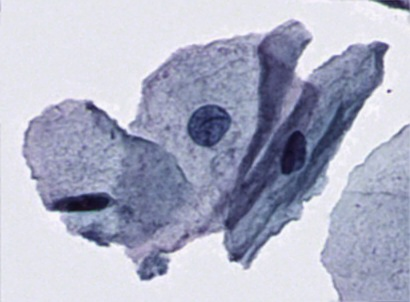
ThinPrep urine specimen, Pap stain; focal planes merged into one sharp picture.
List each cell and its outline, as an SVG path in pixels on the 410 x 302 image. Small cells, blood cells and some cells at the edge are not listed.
1. Superficial squamous epithelial cell: d="M299 21L289 20L267 35L248 33L211 41L205 45L181 47L145 79L141 85V102L130 123L123 147L121 176L115 185V197L121 209L129 246L148 245L163 253H175L197 238L225 230L245 217L269 177L263 164L264 158L281 129L289 123L301 105L306 92V85L296 75L295 67L298 57L311 39V33Z"
2. Superficial squamous epithelial cell: d="M384 42L356 43L325 62L304 81L292 79L287 83V90L295 95L292 111L277 127L266 150L241 171L221 201V219L225 230L223 247L231 263L249 267L266 240L298 219L304 203L324 191L330 163L339 152L362 105L383 80V59L387 53Z"
3. Superficial squamous epithelial cell: d="M37 115L25 132L23 156L35 179L43 204L49 210L63 215L65 225L72 234L91 239L99 245H121L126 249L142 247L159 231L179 220L191 207L193 188L172 156L150 140L126 132L91 101L67 99L49 106Z"
3 superficial squamous cells.